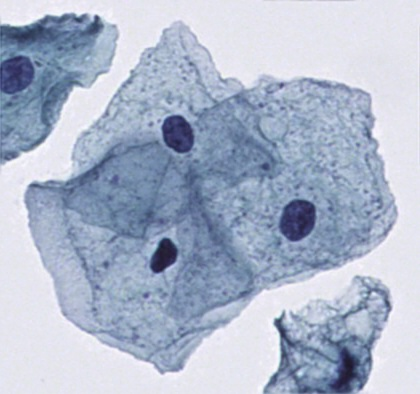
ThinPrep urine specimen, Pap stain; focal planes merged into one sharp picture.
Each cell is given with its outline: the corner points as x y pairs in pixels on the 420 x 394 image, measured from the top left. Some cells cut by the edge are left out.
- [116 26 91 13 44 15 26 27 2 25 0 159 10 161 39 146 56 127 62 107 76 86 91 85 97 76 111 67 120 35]: superficial squamous cell
- [181 21 172 23 163 33 160 42 142 53 138 65 117 90 104 115 81 134 72 153 72 165 76 175 64 183 64 199 72 210 86 221 125 237 146 239 163 233 203 202 208 187 229 187 246 179 261 177 270 173 277 162 277 154 271 143 253 128 248 120 244 100 246 91 240 81 219 76 209 53]: superficial squamous cell
- [364 90 348 89 334 81 270 83 264 79 217 107 203 112 194 126 186 154 181 206 175 227 181 263 167 313 187 322 208 320 214 314 233 311 251 303 270 288 298 285 320 273 345 267 381 242 393 226 398 211 379 156 380 147 371 136 375 117 370 96]: superficial squamous cell
- [29 186 24 193 24 203 28 209 30 233 44 266 53 277 62 314 104 344 152 363 161 373 180 371 203 338 235 318 260 291 249 256 208 206 198 182 188 177 172 153 158 143 120 145 98 164 75 174 70 181 40 181]: superficial squamous cell
- [390 289 374 277 358 275 333 299 312 299 296 311 280 313 274 320 274 327 280 335 280 365 266 384 266 391 360 393 370 378 372 353 391 314 393 299]: superficial squamous cell
Cells identified: 5 superficial squamous cells.